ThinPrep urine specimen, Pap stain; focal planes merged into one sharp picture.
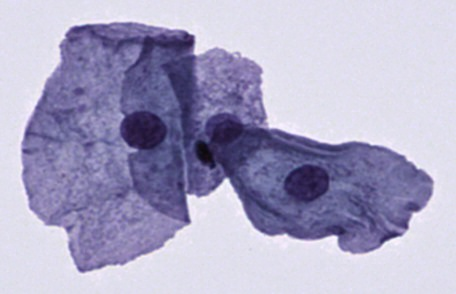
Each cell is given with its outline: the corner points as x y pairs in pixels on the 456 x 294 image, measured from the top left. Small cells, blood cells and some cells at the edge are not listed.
Superficial squamous cell at [220 47 199 55 150 55 131 72 122 91 126 130 139 147 147 119 166 113 172 104 177 108 184 151 184 182 189 193 193 195 208 195 215 186 206 177 209 169 219 171 224 177 231 177 254 157 266 139 268 119 262 99 261 68 252 60]
Superficial squamous cell at [186 31 160 29 138 23 78 25 66 33 60 45 62 60 49 77 36 109 26 123 22 139 22 181 28 195 28 205 38 219 47 225 62 227 66 231 70 254 76 267 82 271 94 271 104 265 127 263 138 255 156 251 190 221 186 205 186 153 192 130 190 116 197 105 199 89 194 38]
Superficial squamous cell at [221 149 228 179 238 193 248 219 261 233 270 237 289 235 302 241 334 237 339 248 355 255 372 252 388 240 405 234 413 214 426 206 434 192 434 181 428 173 391 149 360 141 320 143 279 129 245 129]
Cells identified: 3 superficial squamous cells.